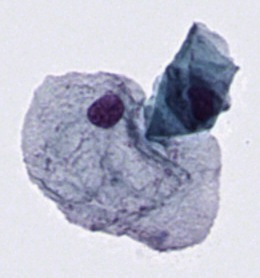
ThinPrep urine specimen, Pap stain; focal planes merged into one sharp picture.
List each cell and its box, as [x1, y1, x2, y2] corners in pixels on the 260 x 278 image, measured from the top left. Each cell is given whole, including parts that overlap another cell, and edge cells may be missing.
Superficial squamous epithelial cell at [144, 23, 239, 145]
Superficial squamous epithelial cell at [22, 71, 222, 253]
2 superficial squamous cells.